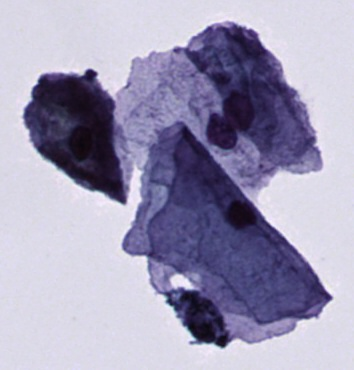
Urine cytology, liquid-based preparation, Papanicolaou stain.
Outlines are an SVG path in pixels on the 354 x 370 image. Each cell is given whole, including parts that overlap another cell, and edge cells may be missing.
1. Superficial squamous cell: d="M241 25L216 23L195 36L184 47L139 57L131 63L127 85L115 96L113 127L115 143L120 153L144 175L165 185L172 201L179 205H228L243 197H255L278 171L314 173L323 165L317 145V133L311 125L309 111L302 99L288 86L282 65L261 45L257 33Z"
2. Superficial squamous cell: d="M43 74L31 93L32 102L23 111V123L29 130L35 151L89 191H101L110 199L125 203L129 197L133 165L118 146L112 97L104 92L96 73L92 70L80 75Z"
3. Superficial squamous cell: d="M161 128L149 150L148 161L143 170L141 195L136 205V220L121 239L122 248L127 254L147 258L148 280L153 291L165 294L177 287H186L198 293L218 313L225 338L231 341L275 336L288 330L292 322L303 318L316 319L324 302L332 294L290 242L264 222L183 121H173Z"
3 superficial squamous cells.